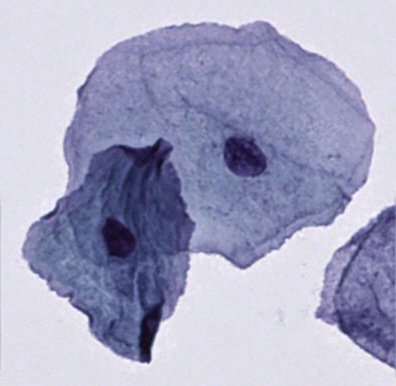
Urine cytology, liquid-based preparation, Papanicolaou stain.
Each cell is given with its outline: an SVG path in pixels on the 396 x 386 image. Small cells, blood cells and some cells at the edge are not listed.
Superficial squamous cell at d="M358 87L332 62L321 55L304 51L264 21H255L237 29L218 23H185L126 39L99 58L78 91L76 115L64 136V157L70 169V187L64 199L66 208L76 223L90 235L98 250L104 254L121 255L134 247L163 255L192 251L222 255L232 265L245 269L278 248L296 231L330 224L345 210L352 195L365 183L372 161V144L376 129Z"
Superficial squamous cell at d="M160 143L142 149L111 147L99 152L79 183L71 187L52 212L39 218L29 229L22 247V254L31 269L47 282L48 287L87 315L90 320V332L116 355L142 363H150L156 333L162 323L172 315L178 299L186 289L190 270V250L196 233L182 197L180 177L173 167L167 147Z"
Cells identified: 2 superficial squamous cells.